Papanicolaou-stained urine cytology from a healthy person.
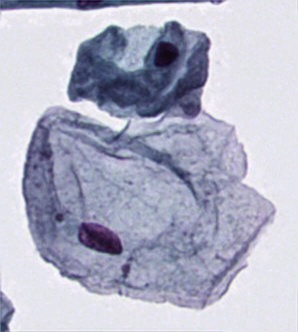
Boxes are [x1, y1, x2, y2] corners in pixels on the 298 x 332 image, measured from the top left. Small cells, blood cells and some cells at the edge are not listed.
Superficial squamous cells: [67, 20, 211, 118]; [23, 106, 275, 310]
In this view: 2 superficial squamous cells.